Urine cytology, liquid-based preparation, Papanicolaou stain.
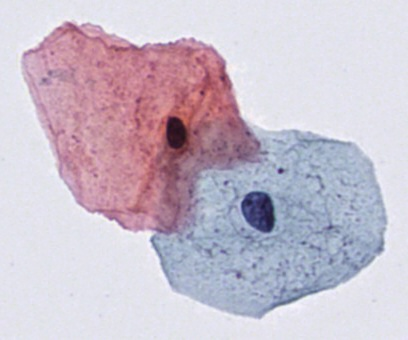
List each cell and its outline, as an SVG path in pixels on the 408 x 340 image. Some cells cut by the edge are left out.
Superficial squamous epithelial cell at d="M60 24L41 43L26 50L22 55V76L28 84L43 132L50 142L60 178L70 188L76 202L85 210L110 218L128 230H150L159 234L190 232L198 217V180L207 170L248 164L260 154L256 130L240 117L224 58L213 47L194 38H183L166 44L135 46L124 38L104 32L96 24Z"
Superficial squamous epithelial cell at d="M238 116L205 125L164 156L158 174L160 189L152 246L158 254L164 274L178 294L236 316L261 318L272 308L296 302L308 294L329 290L364 270L384 250L388 218L374 167L356 145L302 130L265 132L250 127Z"
In this view: 2 superficial squamous cells.